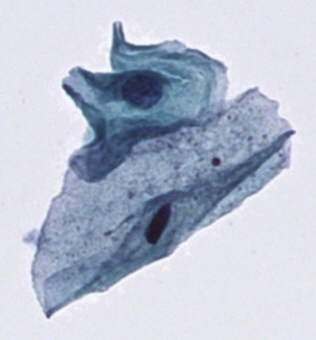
Urine cytology, liquid-based preparation, Papanicolaou stain.
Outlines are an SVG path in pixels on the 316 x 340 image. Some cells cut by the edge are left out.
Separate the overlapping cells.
In this view: 2 superficial squamous cells.
Superficial squamous epithelial cell at d="M62 82V88L76 102L91 126L90 141L115 142L123 148H130L137 140L167 134L188 126L210 127L219 120L226 108L228 72L220 61L194 48H188L177 40L153 46L130 44L126 42L124 29L117 22L114 24V43L110 54L113 70L110 72H88L84 68H72Z"
Superficial squamous epithelial cell at d="M276 102L255 88L231 102L211 104L194 119L164 126L152 118H123L79 147L70 156L62 190L52 201L36 236L32 282L45 315L52 316L66 304L86 294L105 292L126 274L147 263L166 258L194 232L235 209L290 164V142L296 132L282 118Z"